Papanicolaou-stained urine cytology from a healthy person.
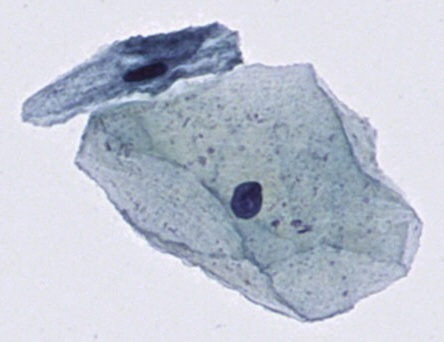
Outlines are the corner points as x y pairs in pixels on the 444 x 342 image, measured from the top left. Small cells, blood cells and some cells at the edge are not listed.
1. Superficial squamous cell: [239 35 226 25 212 23 186 27 171 33 134 35 111 43 26 99 20 117 27 124 53 127 114 99 130 95 157 95 180 79 225 73 242 61]
2. Superficial squamous cell: [93 112 74 162 80 171 90 175 101 186 130 227 159 251 180 257 186 265 200 267 212 279 240 291 251 302 272 312 308 323 346 313 365 296 377 293 403 277 414 261 422 235 422 223 398 187 379 168 376 161 375 132 364 117 344 107 334 97 325 82 316 75 313 66 308 63 282 67 242 65 204 79 181 79 156 96 102 105]
In this view: 2 superficial squamous cells.